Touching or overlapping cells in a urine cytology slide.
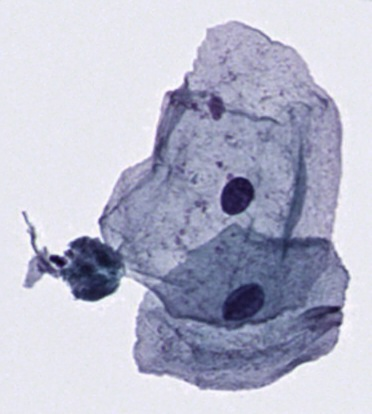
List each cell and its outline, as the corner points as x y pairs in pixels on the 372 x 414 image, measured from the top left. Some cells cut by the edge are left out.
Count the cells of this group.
2 superficial squamous cells.
- [230 21 206 31 184 85 164 95 162 113 156 127 154 151 146 161 123 171 100 216 98 230 107 244 122 255 132 277 142 285 160 292 173 312 181 317 224 329 247 329 264 324 286 309 303 304 330 258 332 230 342 177 342 124 339 111 332 99 314 83 307 65 294 49 272 40 258 29 252 29 239 21]: superficial squamous epithelial cell
- [350 273 331 243 324 239 280 241 255 235 240 227 229 227 210 243 192 251 185 260 152 285 140 303 134 323 134 361 142 373 182 379 200 389 260 389 276 382 298 366 320 359 333 350 340 339]: superficial squamous epithelial cell